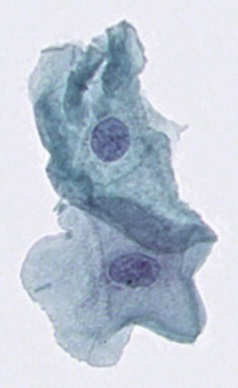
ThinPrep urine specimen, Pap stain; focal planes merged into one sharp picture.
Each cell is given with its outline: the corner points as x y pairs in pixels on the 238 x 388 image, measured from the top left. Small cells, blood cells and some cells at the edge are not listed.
1. Superficial squamous cell: [46 49 29 80 29 97 41 141 51 154 47 176 56 191 69 204 83 209 107 226 119 230 141 248 155 254 178 254 193 243 206 239 207 227 201 218 179 199 171 168 171 138 181 128 169 124 154 111 141 93 139 74 145 66 145 55 133 26 129 22 122 22 109 28 104 35 87 46 72 42]
2. Superficial squamous cell: [60 202 55 208 60 232 37 240 21 268 23 287 52 320 59 346 72 357 97 368 110 368 119 362 129 342 132 328 141 324 173 342 194 343 207 324 207 311 195 286 195 275 209 256 209 250 217 238 212 229 199 216 171 217 117 194 93 194 82 202]
2 superficial squamous cells.